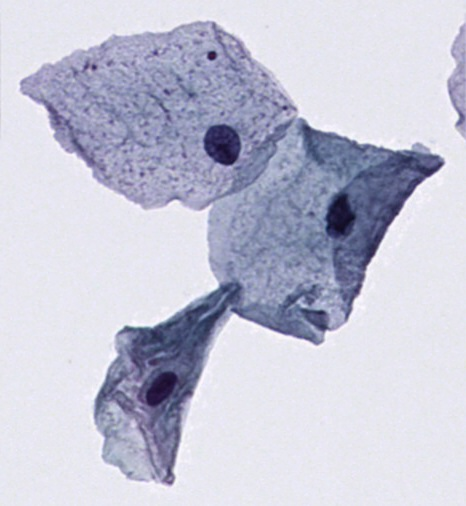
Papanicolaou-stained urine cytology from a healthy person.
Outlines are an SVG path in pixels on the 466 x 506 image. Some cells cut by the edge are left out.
Superficial squamous epithelial cell at d="M217 23L197 21L166 33L115 35L92 49L77 51L55 63L44 64L35 74L24 79L19 89L47 109L53 135L60 146L67 152L80 156L91 167L96 180L105 187L147 209H159L171 201L187 205L190 209H205L219 197L236 193L257 179L273 157L279 141L299 117L296 106L275 75L255 61L240 38L227 33Z"
Superficial squamous epithelial cell at d="M297 119L279 131L272 140L247 153L238 165L231 189L219 196L209 210L207 245L211 270L230 293L233 310L239 317L281 334L321 343L329 331L340 328L348 319L351 307L365 282L367 267L376 255L387 227L397 217L407 197L421 181L437 171L443 161L421 145H415L407 151H391L353 142L343 135L315 131L303 119Z"
Superficial squamous epithelial cell at d="M237 287L223 286L195 300L155 327H124L115 336V347L119 354L110 365L95 399L93 419L105 440L101 451L103 461L120 469L131 481H157L163 485L174 486L175 460L193 395L197 391L212 347L239 302L241 293Z"
Cells identified: 3 superficial squamous cells.